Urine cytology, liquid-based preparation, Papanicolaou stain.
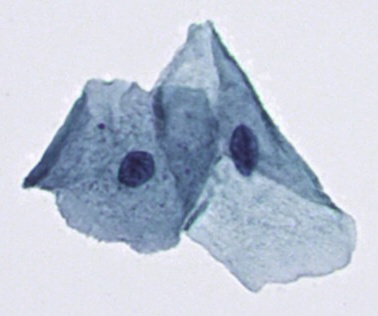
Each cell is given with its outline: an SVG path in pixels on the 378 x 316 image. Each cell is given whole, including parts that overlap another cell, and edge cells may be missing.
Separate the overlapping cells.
Cells identified: 2 superficial squamous cells.
1. Superficial squamous epithelial cell: d="M93 78L85 84L81 97L74 104L66 122L23 186L41 188L53 193L65 222L89 238L102 242H125L140 254H156L173 249L180 242L182 232L201 205L207 180L219 158V136L213 108L205 95L194 90L170 86L149 92L133 81L121 78Z"
2. Superficial squamous epithelial cell: d="M191 25L187 42L159 74L157 83L149 93L159 153L181 202V229L191 239L207 248L252 292H259L266 284H287L307 276H325L344 268L353 256V249L357 244V228L353 218L334 205L306 161L279 132L214 26L209 22Z"